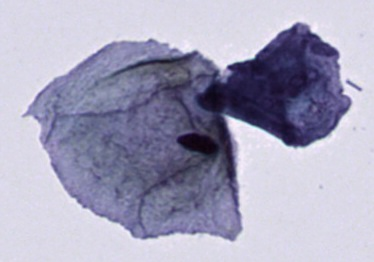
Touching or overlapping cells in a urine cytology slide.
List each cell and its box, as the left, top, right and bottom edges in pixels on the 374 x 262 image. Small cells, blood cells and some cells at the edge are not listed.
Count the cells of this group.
2 superficial squamous cells.
1. Superficial squamous epithelial cell: left=203, top=23, right=351, bottom=147
2. Superficial squamous epithelial cell: left=29, top=39, right=243, bottom=239